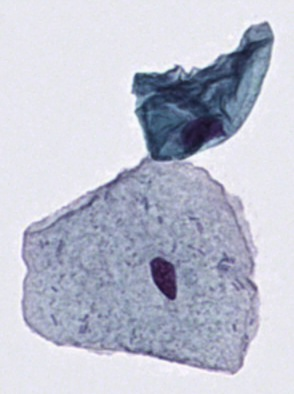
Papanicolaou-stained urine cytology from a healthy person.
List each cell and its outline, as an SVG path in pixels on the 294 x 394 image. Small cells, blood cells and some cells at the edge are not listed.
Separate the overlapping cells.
In this view: 2 superficial squamous cells.
- d="M268 23H257L248 28L235 51L225 53L203 69L183 71L179 67H173L157 75L137 73L134 76L131 88L137 99L135 115L141 123L150 156L160 161L184 159L221 145L240 128L257 101L265 73L269 69L273 31Z": superficial squamous epithelial cell
- d="M25 229L21 256L27 265V275L23 281L21 311L24 321L37 334L55 345L80 347L99 355H148L227 375H234L242 367L249 344L261 323L259 289L253 281L257 249L242 201L239 197L229 194L203 168L179 159L148 157L133 168L120 172L107 185H101Z": superficial squamous epithelial cell